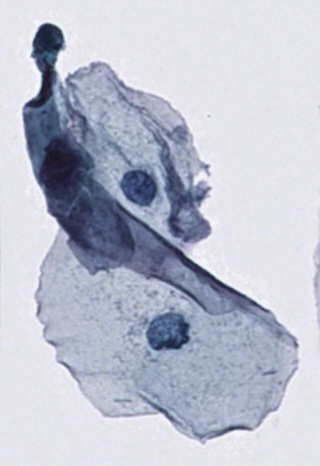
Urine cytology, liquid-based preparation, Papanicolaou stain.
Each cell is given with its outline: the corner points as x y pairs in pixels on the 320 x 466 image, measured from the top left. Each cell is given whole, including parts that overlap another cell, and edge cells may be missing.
Superficial squamous cell at [41 24 36 28 32 44 40 85 35 93 28 96 23 108 23 141 46 208 52 212 55 223 67 229 68 236 64 238 64 243 87 272 102 272 125 266 147 278 163 276 170 270 168 263 170 259 190 255 194 246 202 245 211 237 209 225 200 213 200 208 211 195 211 169 198 158 178 112 162 99 125 87 114 66 91 63 83 70 74 70 64 82 58 67 58 55 63 43 62 34 56 26]
Superficial squamous cell at [91 185 83 204 65 221 63 233 40 266 40 282 36 291 36 318 42 325 45 342 55 349 61 366 78 381 86 399 110 419 160 413 166 416 182 435 196 441 209 441 236 429 250 431 280 407 285 388 298 369 298 343 267 308 254 303 180 255 151 228 132 219 104 191]
2 superficial squamous cells.